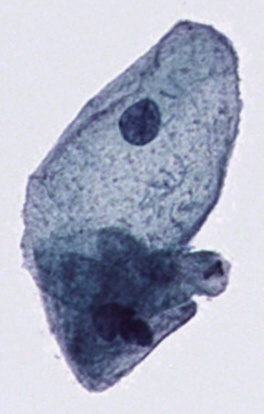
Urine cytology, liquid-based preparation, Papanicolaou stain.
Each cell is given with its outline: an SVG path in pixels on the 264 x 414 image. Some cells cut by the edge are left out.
1. Superficial squamous epithelial cell: d="M214 27L196 21L177 22L150 51L112 79L86 103L29 177L22 209V252L26 268L45 295L62 301L77 311L112 309L138 315H147L169 303L178 258L220 199L240 123L242 99L238 79V53L229 39Z"
2. Superficial squamous epithelial cell: d="M118 227L56 237L40 245L26 261L27 269L42 291L48 325L64 353V359L81 386L90 393H102L124 379L159 343L186 325L198 309L181 277L175 254L148 251L126 229Z"
In this view: 2 superficial squamous cells.